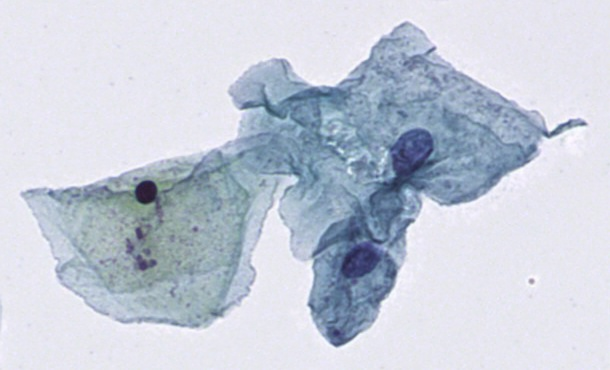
ThinPrep urine specimen, Pap stain; focal planes merged into one sharp picture.
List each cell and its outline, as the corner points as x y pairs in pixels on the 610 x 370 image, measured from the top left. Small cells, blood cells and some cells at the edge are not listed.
- [401 23 378 41 368 59 356 66 345 81 328 90 334 120 326 125 325 137 344 156 353 181 360 186 407 187 425 193 442 205 468 203 485 195 505 174 537 157 541 140 545 136 544 119 541 114 521 109 495 91 455 70 440 58 434 45 412 23]: superficial squamous epithelial cell
- [234 80 228 88 228 99 239 112 236 127 237 155 249 173 288 181 279 210 288 228 294 255 305 264 313 257 337 249 379 240 397 226 403 197 393 164 396 135 390 125 368 104 332 89 310 85 301 78 289 61 283 58 265 61]: superficial squamous epithelial cell
- [294 155 282 140 274 136 238 139 209 153 166 159 83 187 27 189 22 192 22 198 37 217 56 262 55 274 59 282 83 298 89 307 123 323 205 329 215 319 229 314 241 305 253 287 257 273 251 255 269 209 294 174 297 163]: superficial squamous epithelial cell
- [417 189 401 185 377 187 355 211 335 220 322 234 311 257 315 281 309 296 309 309 315 326 331 345 345 345 355 335 368 330 378 317 381 305 395 286 399 269 405 261 407 225 421 210 421 194]: superficial squamous epithelial cell
4 superficial squamous cells.